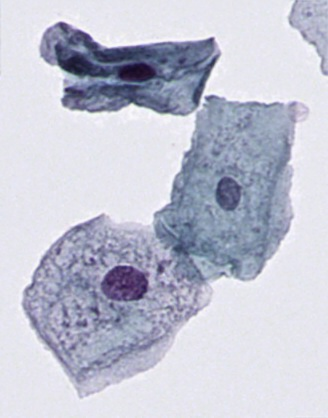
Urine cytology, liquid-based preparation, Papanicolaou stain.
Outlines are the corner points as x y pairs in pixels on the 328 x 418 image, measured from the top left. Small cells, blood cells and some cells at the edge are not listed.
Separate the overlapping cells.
Cells identified: 3 superficial squamous cells.
1. Superficial squamous cell: [40 42 40 55 66 74 63 105 72 111 109 113 128 105 138 105 166 115 190 115 200 105 204 87 220 55 220 48 214 39 179 43 164 41 142 47 100 47 85 33 67 23 52 26 44 33]
2. Superficial squamous cell: [208 93 194 121 192 147 185 153 182 168 176 175 173 201 157 214 156 237 169 252 177 276 184 281 225 277 244 282 254 281 262 274 269 259 295 224 291 196 294 169 289 163 289 154 299 114 299 102 238 102 219 94]
3. Superficial squamous cell: [106 213 80 223 63 234 45 253 30 284 22 293 22 307 39 340 58 359 81 397 88 397 104 387 154 367 173 344 179 328 212 299 212 289 201 266 179 244 145 225 116 223]